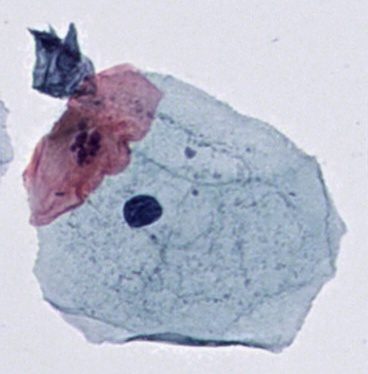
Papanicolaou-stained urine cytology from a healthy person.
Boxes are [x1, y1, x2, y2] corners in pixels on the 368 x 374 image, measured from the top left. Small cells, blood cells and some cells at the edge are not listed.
1. Superficial squamous epithelial cell: [29, 20, 100, 98]
2. Superficial squamous epithelial cell: [22, 63, 162, 227]
3. Superficial squamous epithelial cell: [27, 63, 346, 353]
Cells identified: 3 superficial squamous cells.